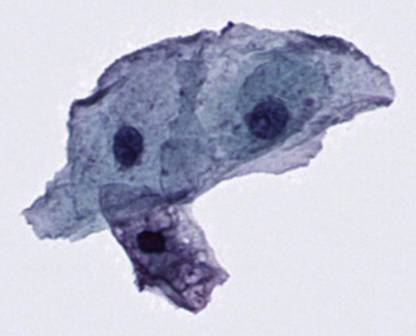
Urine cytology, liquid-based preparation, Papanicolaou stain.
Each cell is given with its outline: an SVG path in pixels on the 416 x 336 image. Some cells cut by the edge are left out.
Superficial squamous epithelial cell at d="M389 77L360 49L336 36H312L300 30H258L247 24L230 22L218 34L203 30L190 38L181 39L187 43L189 49L188 55L176 69L182 113L174 124L172 134L160 150L158 194L169 202H187L223 179L252 172L282 174L303 167L322 150L324 132L330 127L342 124L356 114L386 108L394 102L396 93Z"
Superficial squamous epithelial cell at d="M216 32L202 30L186 38L162 40L154 46L122 56L102 74L92 94L73 103L68 116V163L48 182L44 195L33 201L23 214L33 233L44 240H82L108 226L128 224L166 204H188L215 185L220 178L211 142L202 130L194 106L196 94L208 76L206 52L217 42Z"
Superficial squamous epithelial cell at d="M108 187L102 201L104 216L113 236L134 266V286L142 292H154L164 296L172 305L180 306L190 313L202 312L215 287L225 282L230 274L220 266L204 230L195 221L189 206L183 202H167L153 187L145 184L116 182Z"
In this view: 3 superficial squamous cells.